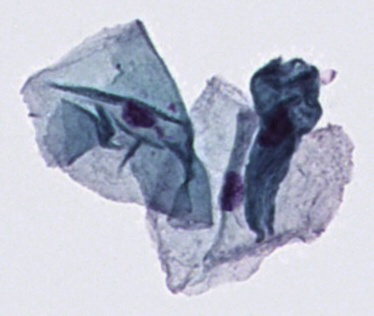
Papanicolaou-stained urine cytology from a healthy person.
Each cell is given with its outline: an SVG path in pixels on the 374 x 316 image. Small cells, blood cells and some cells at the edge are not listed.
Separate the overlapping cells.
Cells identified: 3 superficial squamous cells.
1. Superficial squamous epithelial cell: d="M307 61L294 60L283 63L281 58H276L251 81V91L260 118V130L250 150L244 191L246 219L257 237V245L275 237V202L280 185L289 174L294 155L306 135L324 117V108L320 101L321 78L318 68Z"
2. Superficial squamous epithelial cell: d="M23 84L21 95L34 126L38 151L47 169L61 170L99 199L131 202L163 215L171 229L202 231L213 226L210 179L194 149L193 122L187 114L176 82L140 18L106 28L91 36L61 58L39 68Z"
3. Superficial squamous epithelial cell: d="M341 126L333 123L319 130L305 129L252 103L230 80L211 75L176 134L169 157L153 187L148 208L147 226L167 275L170 292L175 297L208 295L253 279L259 274L266 260L288 243L297 242L303 246L315 244L325 234L337 214L356 166L355 145Z"